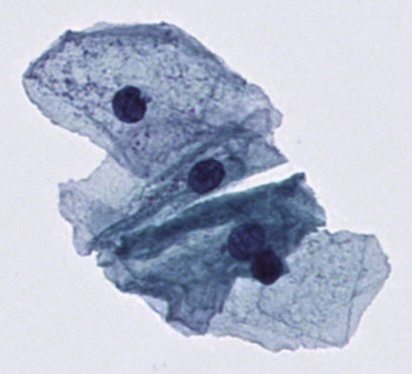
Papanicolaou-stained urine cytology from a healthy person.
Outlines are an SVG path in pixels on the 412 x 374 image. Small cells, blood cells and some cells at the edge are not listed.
Superficial squamous epithelial cell at d="M22 77L24 91L31 102L53 123L92 139L107 150L115 164L140 182L149 185H162L187 173L198 161L220 147L234 143H271L272 131L282 121V115L273 108L258 85L234 73L218 55L196 41L192 35L167 23H96L82 31H66L31 63Z"
Superficial squamous epithelial cell at d="M290 159L270 148L242 123L230 122L220 127H210L179 115H160L132 124L116 142L102 168L91 178L68 180L60 184V212L72 226L78 255L91 258L100 250H117L129 233L155 227L209 193L222 191L246 178L285 167Z"
Superficial squamous epithelial cell at d="M328 215L310 188L306 173L296 172L276 183L253 185L213 196L183 209L161 224L126 232L121 243H105L98 260L107 277L116 285L131 293L145 294L173 331L191 340H200L208 332L216 315L225 309L237 279L286 275L289 272L288 260L299 243L319 227L325 226Z"
Superficial squamous epithelial cell at d="M129 277L130 285L142 296L151 312L167 321L184 338H245L264 348L291 352L304 347L341 348L347 345L364 312L391 277V267L387 263L385 250L372 234L358 233L351 229L338 232L323 230L315 233L303 228L263 223L236 233L202 238L171 259L144 266Z"
Cells identified: 4 superficial squamous cells.